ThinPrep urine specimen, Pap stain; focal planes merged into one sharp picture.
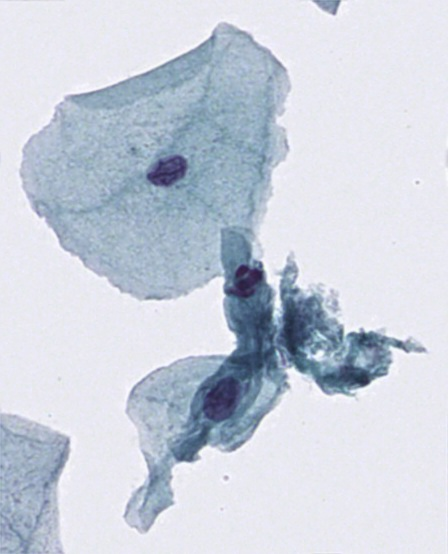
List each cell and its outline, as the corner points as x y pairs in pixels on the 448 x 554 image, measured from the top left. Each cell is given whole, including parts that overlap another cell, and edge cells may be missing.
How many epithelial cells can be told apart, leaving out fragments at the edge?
2 superficial squamous cells.
1. Superficial squamous epithelial cell: [229 23 220 24 208 40 162 67 100 91 66 96 57 105 49 124 30 137 24 145 20 177 33 209 56 231 59 242 66 251 80 259 88 269 105 277 116 288 142 301 160 301 187 295 208 284 222 272 226 275 233 274 249 264 254 258 258 231 272 196 273 169 288 156 286 131 278 125 290 90 288 73 268 49 254 41 246 31]
2. Superficial squamous epithelial cell: [267 317 250 315 238 319 237 333 228 360 199 387 181 429 172 438 168 454 174 464 188 466 202 448 235 430 250 412 266 383 277 343 277 328]